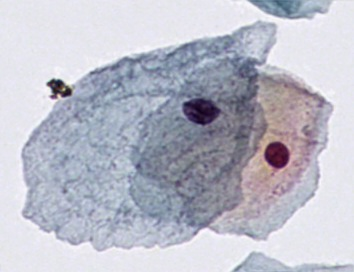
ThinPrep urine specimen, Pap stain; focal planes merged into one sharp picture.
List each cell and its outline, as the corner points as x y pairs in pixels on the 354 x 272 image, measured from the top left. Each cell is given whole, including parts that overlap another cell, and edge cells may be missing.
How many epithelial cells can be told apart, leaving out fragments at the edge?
Cells identified: 2 superficial squamous cells.
1. Superficial squamous cell: [275 25 257 22 239 28 227 36 203 38 181 46 168 46 145 54 126 56 97 68 76 82 69 95 54 106 23 147 23 176 29 188 23 206 24 216 44 230 53 232 65 243 89 242 98 250 171 246 188 241 201 228 219 220 238 204 243 191 243 173 253 160 267 128 266 116 257 99 259 70 277 38]
2. Superficial squamous cell: [211 64 192 78 182 91 154 110 139 127 135 141 134 202 149 214 177 214 197 228 206 226 217 234 246 236 261 242 284 226 317 192 321 178 319 156 329 139 327 124 333 106 300 77 277 66 249 60]